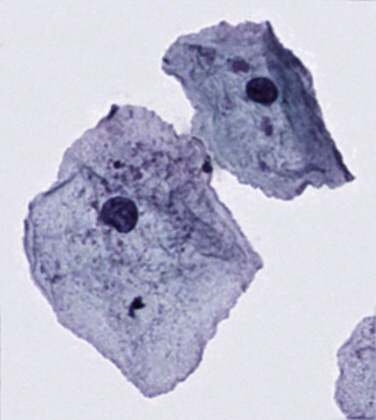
Urine cytology, liquid-based preparation, Papanicolaou stain.
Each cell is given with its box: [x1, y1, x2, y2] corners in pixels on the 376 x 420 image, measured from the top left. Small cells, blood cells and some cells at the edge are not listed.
Superficial squamous cells: [160, 22, 354, 200]; [22, 104, 262, 398]
2 superficial squamous cells.